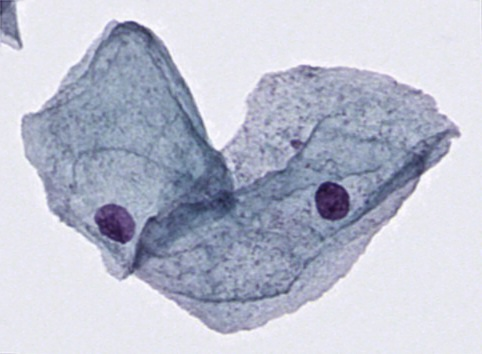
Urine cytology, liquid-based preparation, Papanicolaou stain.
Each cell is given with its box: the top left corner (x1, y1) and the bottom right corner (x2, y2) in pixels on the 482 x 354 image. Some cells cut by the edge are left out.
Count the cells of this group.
Cells identified: 2 superficial squamous cells.
Superficial squamous epithelial cell at x1=21, y1=21, x2=235, y2=279
Superficial squamous epithelial cell at x1=135, y1=65, x2=459, y2=333